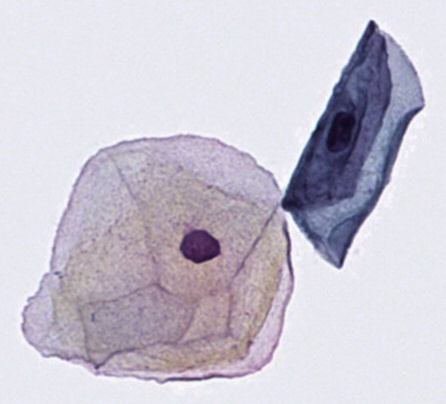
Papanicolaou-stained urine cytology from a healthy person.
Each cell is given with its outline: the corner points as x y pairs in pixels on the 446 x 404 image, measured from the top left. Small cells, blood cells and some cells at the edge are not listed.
- [374 22 367 26 363 38 350 56 331 100 291 176 281 205 295 219 301 232 309 238 318 253 336 268 341 268 344 264 350 243 389 183 406 128 425 106 419 76 409 56]: superficial squamous cell
- [275 176 258 165 251 155 221 140 193 134 127 140 99 151 85 162 79 172 79 178 73 186 55 232 49 272 42 277 38 290 25 305 21 330 26 341 47 358 59 358 85 366 99 376 131 376 153 382 202 382 212 378 238 378 259 371 271 362 279 344 285 309 293 294 294 285 289 225 279 209 281 190]: superficial squamous cell
Cells identified: 2 superficial squamous cells.